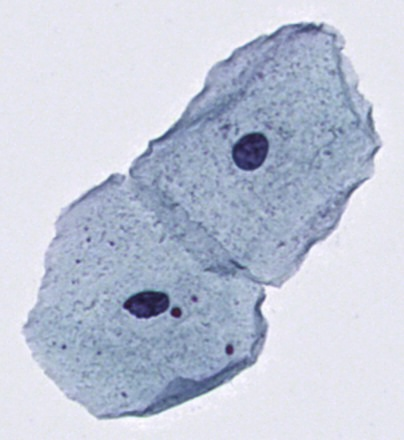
Urine cytology, liquid-based preparation, Papanicolaou stain.
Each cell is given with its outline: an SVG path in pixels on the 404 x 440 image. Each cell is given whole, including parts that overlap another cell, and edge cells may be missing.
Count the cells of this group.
Cells identified: 2 superficial squamous cells.
- d="M329 24H287L270 35L252 40L235 51L230 58L214 65L203 90L187 106L179 121L166 134L151 141L128 172V182L137 198L160 220L168 235L191 253L206 270L220 274H242L265 286L284 284L297 271L312 246L333 232L352 192L374 174V156L382 140L372 122V105L358 90L356 71L344 54L343 36Z": superficial squamous epithelial cell
- d="M124 174L111 175L71 203L56 221V233L44 255V276L38 289V300L24 325V336L29 348L48 378L70 400L82 404L100 420L156 415L218 388L257 361L268 336V322L262 314L266 288L224 250L211 231L198 220L190 218L165 192L150 184L136 182Z": superficial squamous epithelial cell